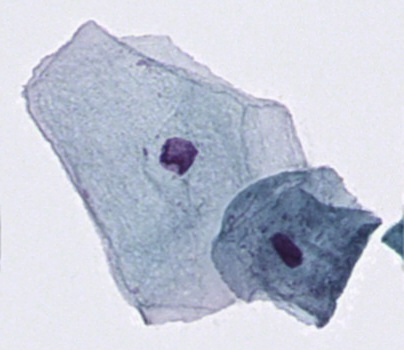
Touching or overlapping cells in a urine cytology slide.
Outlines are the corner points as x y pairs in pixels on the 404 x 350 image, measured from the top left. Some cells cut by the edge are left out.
- [84 23 65 46 36 65 33 76 24 88 24 99 28 115 54 149 97 229 110 273 122 297 137 308 148 325 173 321 190 323 232 305 236 299 262 299 264 285 260 260 269 246 287 231 292 218 292 202 305 193 310 180 310 169 289 111 278 101 260 99 232 87 182 52 165 35 115 37 97 22]: superficial squamous cell
- [329 167 273 175 248 185 227 209 222 229 212 247 214 267 238 297 244 301 269 299 287 314 318 329 326 326 331 319 352 269 380 225 380 217 362 211 337 172]: superficial squamous cell
In this view: 2 superficial squamous cells.